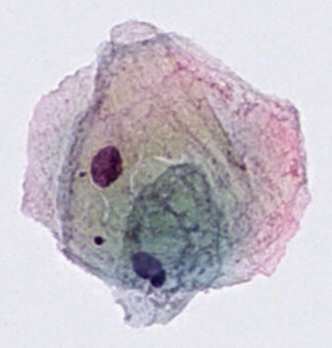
Papanicolaou-stained urine cytology from a healthy person.
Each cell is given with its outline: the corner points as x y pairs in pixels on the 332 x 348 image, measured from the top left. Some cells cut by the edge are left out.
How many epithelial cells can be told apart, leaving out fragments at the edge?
Cells identified: 2 superficial squamous cells.
1. Superficial squamous epithelial cell: [114 27 109 40 97 50 93 65 69 76 37 104 28 131 28 168 24 177 23 213 30 218 36 218 56 236 60 251 69 261 113 286 116 292 139 288 155 294 195 294 201 290 243 284 256 276 272 276 288 248 288 242 298 232 302 215 312 202 308 190 306 150 298 110 286 99 254 89 198 44 179 34 160 32 155 25 138 20 126 21]
2. Superficial squamous epithelial cell: [200 165 181 163 166 171 144 188 132 204 123 233 120 255 109 281 123 307 125 321 131 326 161 326 178 318 194 296 223 280 223 267 219 260 223 215 215 204 215 189]